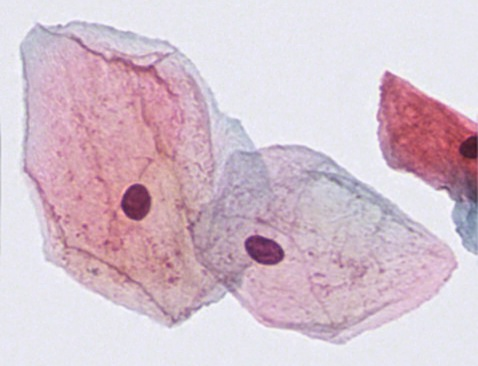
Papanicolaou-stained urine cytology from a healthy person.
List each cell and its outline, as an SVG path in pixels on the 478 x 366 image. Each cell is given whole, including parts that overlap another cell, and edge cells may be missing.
Superficial squamous epithelial cell at d="M35 25L19 49L23 65L25 107L21 171L41 224L43 254L49 263L62 268L69 277L93 293L165 327H177L205 305L215 303L227 292L233 291L245 275L251 261L249 244L258 233L261 219L271 199V177L266 161L253 147L241 123L217 109L214 97L196 66L171 43L87 21H71L65 25Z"
Superficial squamous epithelial cell at d="M191 226L195 253L201 264L257 322L273 329L297 331L333 345H345L353 337L413 311L437 295L457 267L452 251L431 231L395 207L379 192L339 167L327 155L302 145H271L258 151L249 149L230 156L219 169L213 199Z"
In this view: 2 superficial squamous cells.